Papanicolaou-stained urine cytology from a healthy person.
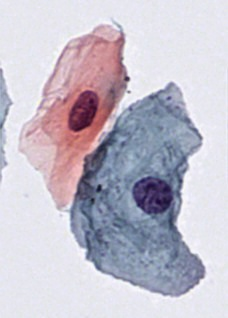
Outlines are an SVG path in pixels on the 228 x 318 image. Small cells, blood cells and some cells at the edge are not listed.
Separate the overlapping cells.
Cells identified: 2 superficial squamous cells.
- d="M110 23H100L90 33L67 42L44 83L38 108L22 128L18 148L28 163L43 174L55 205L64 211L78 197L80 189L95 178L106 161V144L128 87V70L124 65L126 37L121 28Z": superficial squamous epithelial cell
- d="M168 83L122 112L112 131L92 151L70 205V226L72 234L89 261L100 272L160 295L181 297L196 287L206 273L205 265L189 249L178 231V216L182 211V185L188 173V161L191 155L202 147L204 137L188 115L177 85Z": superficial squamous epithelial cell